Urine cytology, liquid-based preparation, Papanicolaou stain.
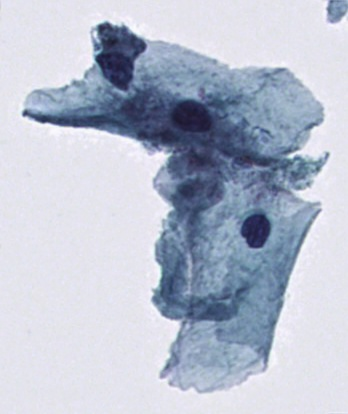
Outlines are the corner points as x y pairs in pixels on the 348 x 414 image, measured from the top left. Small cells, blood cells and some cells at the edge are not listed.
Superficial squamous epithelial cell at [22 109 27 119 38 123 106 131 112 135 134 139 148 152 169 153 166 165 177 177 221 173 222 161 225 159 262 163 293 153 305 145 310 131 324 121 324 109 314 95 292 72 283 67 232 69 186 47 165 41 140 41 131 51 124 47 106 49 96 54 94 67 82 79 60 87 32 91 25 99]
Superficial squamous epithelial cell at [153 184 169 204 180 209 271 207 312 189 310 187 332 154 272 154 261 149 229 144 190 146 177 150 158 169]
Superficial squamous epithelial cell at [275 165 250 164 227 183 215 167 207 166 187 180 172 204 172 209 166 213 161 235 154 245 154 257 161 267 162 275 152 303 164 317 182 323 160 376 177 389 217 393 236 387 253 375 264 372 268 365 290 275 303 241 320 211 318 203 303 201 285 188]
3 superficial squamous cells.